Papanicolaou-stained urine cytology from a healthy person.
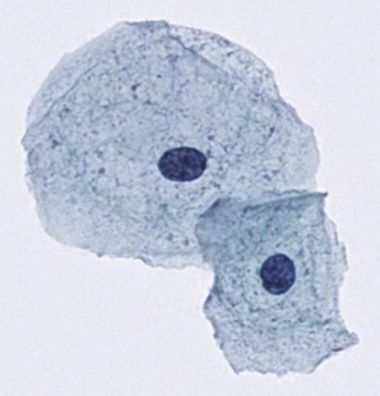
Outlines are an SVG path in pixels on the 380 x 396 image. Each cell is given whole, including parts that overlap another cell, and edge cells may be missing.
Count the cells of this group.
In this view: 2 superficial squamous cells.
Superficial squamous epithelial cell at d="M121 22L82 48L64 56L48 74L28 109V125L22 138L28 156L26 182L36 200L39 220L50 236L66 246L84 248L100 256L140 258L159 268L216 266L247 248L269 242L322 201L323 193L314 188L320 155L313 130L298 118L288 102L283 101L278 93L274 75L264 62L234 42L211 32L173 26L163 20Z"
Superficial squamous epithelial cell at d="M316 190L286 192L265 200L224 198L211 207L198 224V239L204 258L214 268V284L202 306L203 312L212 323L218 346L236 372H262L284 376L290 372L307 374L336 352L358 344V337L342 320L338 304L341 284L348 268L346 250L338 238L333 221L324 212V195Z"